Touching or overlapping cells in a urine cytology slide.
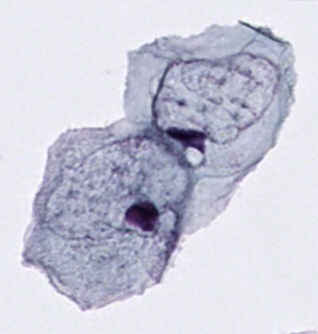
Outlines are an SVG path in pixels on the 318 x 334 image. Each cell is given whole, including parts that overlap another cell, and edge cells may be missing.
1. Superficial squamous epithelial cell: d="M260 24L232 21L229 24L206 26L191 35L165 34L134 48L124 56L121 108L130 146L137 154L133 182L128 190V205L145 230L159 239L172 241L190 238L214 226L246 175L272 145L291 113L297 93L293 47L288 40L273 36Z"
2. Superficial squamous epithelial cell: d="M197 134L161 129L153 123L121 119L109 127L70 129L56 138L48 149L43 180L35 193L33 218L25 233L24 265L43 273L55 291L71 299L84 311L139 296L158 284L178 250L181 239L195 230L193 202L199 185V163L203 147Z"
2 superficial squamous cells.